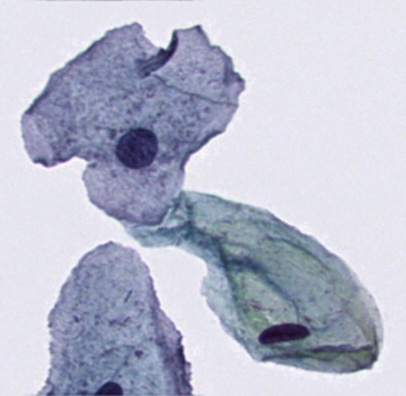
Urine cytology, liquid-based preparation, Papanicolaou stain.
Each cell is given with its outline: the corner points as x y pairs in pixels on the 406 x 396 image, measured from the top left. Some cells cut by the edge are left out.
- [199 26 174 31 171 45 167 49 158 48 151 43 142 26 136 22 109 31 84 53 52 73 42 93 21 118 21 135 31 160 47 168 63 164 71 158 85 160 87 164 83 180 87 196 94 205 120 221 127 230 156 226 165 220 168 210 183 188 185 164 209 140 226 129 236 113 237 101 242 94 245 80 234 69 231 58 221 48 213 46 204 29]: superficial squamous cell
- [131 229 132 237 141 246 170 246 199 256 207 262 209 272 201 286 203 297 228 335 257 362 274 362 328 374 354 374 373 368 383 344 383 326 375 300 339 256 325 250 315 239 264 209 251 204 231 202 211 194 184 190 170 203 158 224 140 224]: superficial squamous cell
In this view: 2 superficial squamous cells.